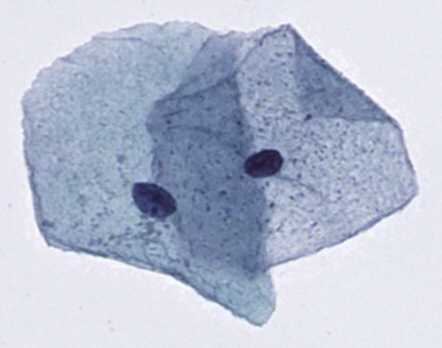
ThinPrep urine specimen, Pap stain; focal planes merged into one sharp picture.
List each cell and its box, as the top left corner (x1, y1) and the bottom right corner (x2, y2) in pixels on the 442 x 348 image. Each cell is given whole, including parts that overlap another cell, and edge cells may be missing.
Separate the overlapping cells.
2 superficial squamous cells.
Superficial squamous epithelial cell at x1=135, y1=24, x2=419, y2=270
Superficial squamous epithelial cell at x1=23, y1=22, x2=277, y2=326